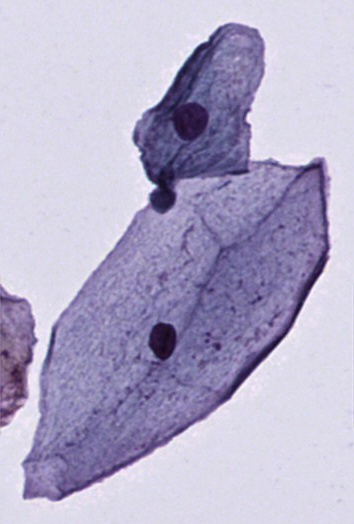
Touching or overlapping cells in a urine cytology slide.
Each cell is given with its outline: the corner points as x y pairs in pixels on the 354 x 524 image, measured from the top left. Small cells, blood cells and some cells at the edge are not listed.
Superficial squamous epithelial cell at [255 28 236 22 220 26 205 43 195 48 177 74 167 96 155 108 145 113 135 126 131 140 141 154 142 166 148 178 158 188 173 190 182 180 231 176 240 173 248 165 251 126 247 121 247 114 265 73 265 46]
Superficial squamous epithelial cell at [323 159 315 158 306 166 287 166 274 160 250 162 230 154 194 154 179 164 155 188 148 206 134 215 121 240 97 266 72 303 55 320 49 338 47 358 39 373 41 418 35 430 31 452 23 463 25 498 61 500 149 456 230 399 242 381 285 338 331 254 327 218 329 172]
In this view: 2 superficial squamous cells.